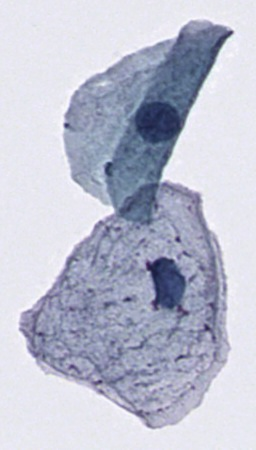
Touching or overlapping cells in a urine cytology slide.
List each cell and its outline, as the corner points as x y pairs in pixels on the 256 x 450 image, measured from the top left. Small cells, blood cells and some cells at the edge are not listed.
- [226 25 215 25 203 19 186 23 175 39 152 45 120 59 108 71 91 77 79 86 70 99 62 131 70 174 79 186 112 206 117 214 131 223 148 223 156 210 158 187 164 167 184 127 187 113 198 97 198 91 210 73 220 47 232 35 232 29]: superficial squamous cell
- [171 181 147 183 121 200 115 214 95 224 89 236 77 244 54 285 24 311 19 319 26 347 44 373 58 375 100 393 140 417 146 427 152 429 169 427 196 409 205 397 213 378 226 365 230 353 226 333 226 275 218 239 204 219 199 194]: superficial squamous cell
In this view: 2 superficial squamous cells.